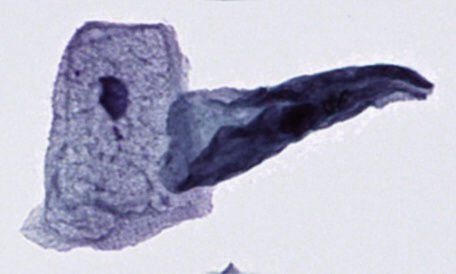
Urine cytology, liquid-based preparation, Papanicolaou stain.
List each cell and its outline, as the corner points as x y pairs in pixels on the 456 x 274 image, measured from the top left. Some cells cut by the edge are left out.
Superficial squamous cell at [434 85 406 67 368 65 301 77 274 87 224 87 210 91 188 91 176 98 168 110 166 125 170 145 160 170 162 183 167 190 180 195 199 187 214 187 285 150 287 144 310 133 348 121 365 109 382 109 398 101 424 101 432 95]
Superficial squamous cell at [165 23 139 25 93 21 81 26 71 39 60 61 52 93 53 119 44 162 46 197 22 227 26 239 54 251 70 251 78 247 119 251 141 243 183 221 208 215 211 211 212 197 209 189 213 181 206 160 208 139 200 119 200 98 196 92 188 90 189 61 178 45 176 31]
In this view: 2 superficial squamous cells.